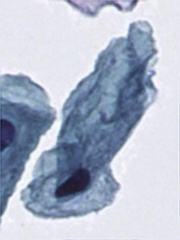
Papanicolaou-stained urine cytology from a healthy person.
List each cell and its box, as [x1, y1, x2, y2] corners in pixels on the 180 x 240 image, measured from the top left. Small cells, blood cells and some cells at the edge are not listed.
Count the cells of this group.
In this view: 2 superficial squamous cells.
- [58, 20, 158, 168]: superficial squamous epithelial cell
- [20, 142, 120, 220]: superficial squamous epithelial cell